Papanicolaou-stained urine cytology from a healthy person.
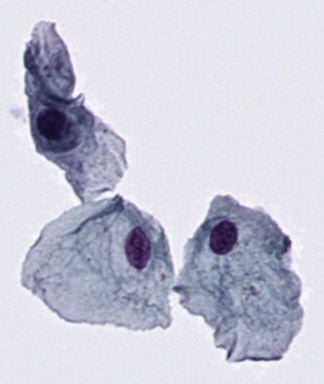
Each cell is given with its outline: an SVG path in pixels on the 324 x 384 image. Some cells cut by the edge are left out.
1. Superficial squamous epithelial cell: d="M41 19L33 29L24 50L25 69L48 96L59 103H71L76 76L68 43L52 20Z"
2. Superficial squamous epithelial cell: d="M28 72L25 86L30 113V135L40 155L64 170L66 180L81 201L86 204L102 202L111 195L126 172L124 138L93 115L82 97L61 94L47 88Z"
3. Superficial squamous epithelial cell: d="M44 226L25 256L20 280L22 285L36 294L52 312L67 322L109 324L130 330L166 328L172 324V308L168 297L174 284L176 269L168 237L162 224L155 217L120 196H112L92 204L74 206Z"
4. Superficial squamous epithelial cell: d="M221 194L213 198L207 216L184 244L182 268L178 272L174 290L184 308L210 324L214 331V341L226 352L228 361L234 364L275 362L286 354L290 342L300 332L304 322V310L300 302L302 282L292 268V242L265 210L254 206H242L232 196Z"
4 superficial squamous cells.